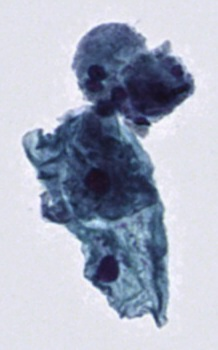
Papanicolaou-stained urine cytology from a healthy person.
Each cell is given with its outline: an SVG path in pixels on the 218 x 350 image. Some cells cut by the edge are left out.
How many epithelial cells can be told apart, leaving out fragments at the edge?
2 superficial squamous cells.
Superficial squamous epithelial cell at d="M95 103L82 113L81 128L65 169L67 194L82 219L110 220L141 214L157 203L159 193L145 180L138 157L123 141L113 114L104 105Z"
Superficial squamous epithelial cell at d="M73 108L57 116L60 122L51 134L44 136L42 127H38L22 138V144L47 190L42 197V214L50 223L67 229L82 242V252L86 259L83 277L106 296L108 305L118 318L129 319L151 313L155 328L161 329L168 323L169 253L162 201L155 188V166L144 156L131 134L108 111L93 104Z"